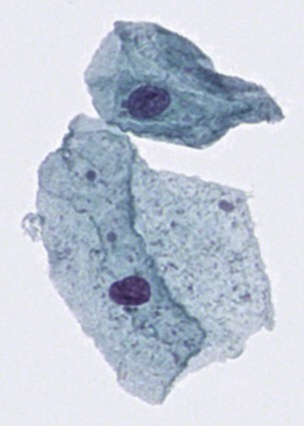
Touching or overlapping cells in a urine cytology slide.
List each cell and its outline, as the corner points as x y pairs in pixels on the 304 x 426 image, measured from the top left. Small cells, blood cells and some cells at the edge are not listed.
1. Superficial squamous epithelial cell: [84 71 84 82 101 118 116 129 144 139 192 149 205 149 232 127 248 123 280 123 284 118 282 109 265 90 254 83 218 74 208 57 191 41 176 32 146 21 117 22]
2. Superficial squamous epithelial cell: [78 115 71 120 63 143 43 160 38 168 36 207 42 241 48 253 50 279 83 329 94 339 104 359 114 368 121 387 153 405 160 405 168 397 173 384 184 373 198 370 208 363 238 357 250 335 260 329 273 328 276 319 270 280 254 232 254 221 245 194 236 188 182 173 154 171 146 165 129 137 119 129 91 115]
2 superficial squamous cells.